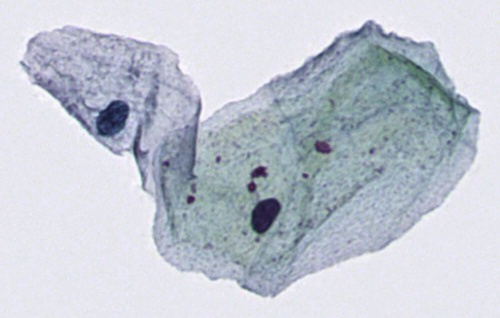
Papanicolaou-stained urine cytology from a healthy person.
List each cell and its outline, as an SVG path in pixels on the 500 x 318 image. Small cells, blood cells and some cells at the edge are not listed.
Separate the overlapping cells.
2 superficial squamous cells.
Superficial squamous cell at d="M33 36L22 59V69L30 81L52 95L106 149L116 155L134 156L140 166L143 190L157 199H170L180 194L192 177L196 161V139L202 100L193 81L180 69L177 55L164 46L79 27H61Z"
Superficial squamous cell at d="M481 114L455 90L432 42L414 41L387 33L376 21H369L361 29L338 35L322 53L309 58L294 72L273 78L250 98L224 105L202 123L188 125L169 138L156 162L154 193L158 210L152 233L156 247L162 257L178 270L188 273L198 271L217 281L232 279L256 295L274 297L302 275L324 270L365 253L379 251L406 233L422 215L441 206L473 163L478 147Z"